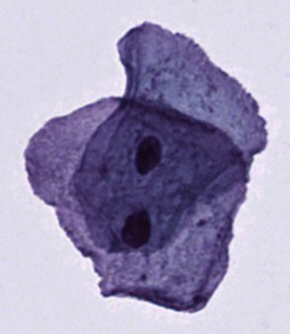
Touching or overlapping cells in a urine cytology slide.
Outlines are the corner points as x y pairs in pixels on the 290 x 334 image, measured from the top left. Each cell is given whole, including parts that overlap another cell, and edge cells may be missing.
- [156 24 149 27 132 27 120 35 116 52 125 80 121 102 104 129 88 147 71 185 74 203 84 221 90 242 96 251 139 256 172 253 171 248 186 227 195 204 204 192 227 173 255 160 268 142 268 123 258 111 253 95 239 78 207 57 186 36]: superficial squamous cell
- [30 137 23 154 27 188 50 206 68 239 93 263 97 288 103 299 177 310 197 311 207 306 225 274 232 231 249 187 250 160 244 145 238 139 183 105 157 98 119 94 104 95 81 103]: superficial squamous cell
2 superficial squamous cells.